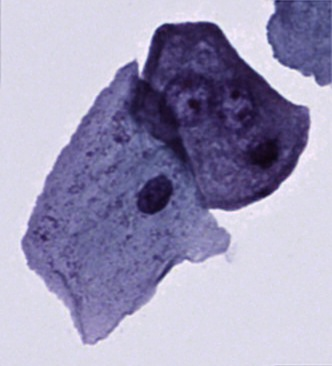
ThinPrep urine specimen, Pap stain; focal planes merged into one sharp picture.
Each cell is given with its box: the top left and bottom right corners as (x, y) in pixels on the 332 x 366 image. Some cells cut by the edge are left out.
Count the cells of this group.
Cells identified: 2 superficial squamous cells.
Superficial squamous cell at (128, 21), (310, 211)
Superficial squamous cell at (22, 61), (230, 345)